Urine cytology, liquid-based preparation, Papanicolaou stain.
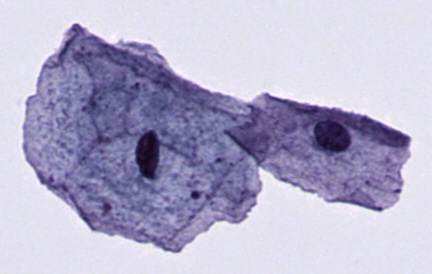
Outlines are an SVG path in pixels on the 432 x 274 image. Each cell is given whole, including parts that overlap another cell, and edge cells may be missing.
- d="M70 27L57 52L44 61L38 79V90L26 101L22 145L28 163L34 168L42 185L65 200L90 228L98 233L150 243L171 253L185 248L193 238L218 221L242 222L260 195L262 185L258 162L266 153L269 144L268 129L254 107L232 95L214 93L188 79H182L173 72L165 58L152 45L136 41H124L113 45L102 41L80 25Z": superficial squamous epithelial cell
- d="M252 101L250 116L238 135L245 150L262 169L282 182L316 194L329 203H351L372 211H385L397 202L404 186L402 166L412 147V141L406 133L382 125L360 113L306 105L274 97L269 93H263Z": superficial squamous epithelial cell
2 superficial squamous cells.